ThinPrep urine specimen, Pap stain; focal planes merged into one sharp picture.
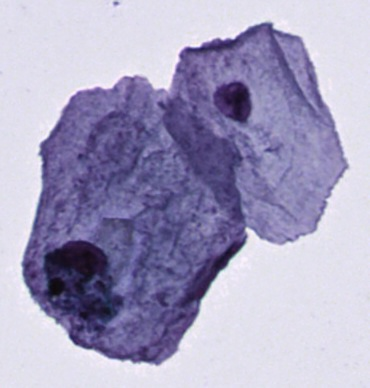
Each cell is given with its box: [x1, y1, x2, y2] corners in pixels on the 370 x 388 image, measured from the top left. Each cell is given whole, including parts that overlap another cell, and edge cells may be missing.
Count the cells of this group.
Cells identified: 2 superficial squamous cells.
- [163, 22, 349, 244]: superficial squamous epithelial cell
- [23, 76, 245, 364]: superficial squamous epithelial cell